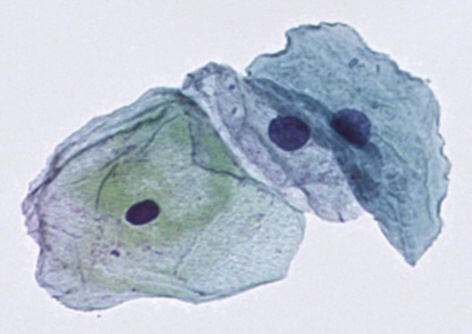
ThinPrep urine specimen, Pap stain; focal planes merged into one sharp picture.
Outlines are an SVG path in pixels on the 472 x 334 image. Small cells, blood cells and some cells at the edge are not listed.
- d="M287 32L281 51L262 55L246 68V81L253 98L269 114L299 125L313 142L340 162L357 203L370 213L404 260L415 264L441 233L443 223L440 207L449 195L453 160L442 152L444 140L440 135V110L434 90L422 78L407 74L396 67L387 54L367 48L349 25L322 24L317 28L303 26Z": superficial squamous epithelial cell
- d="M185 76L181 94L194 133V159L203 167L228 175H238L244 171L252 173L279 191L294 208L303 213L312 211L326 221L347 223L360 214L362 202L358 197V189L374 183L363 155L321 103L300 91L264 77L248 73L239 75L232 67L222 63H208Z": superficial squamous epithelial cell
- d="M306 215L284 192L245 173L233 150L218 133L206 109L184 92L170 87H154L134 104L98 117L69 136L64 143L59 144L44 173L32 181L29 195L22 201V213L28 235L40 243L36 280L41 288L56 300L78 311H102L129 299L141 297H173L196 305L213 299L232 297L262 283L284 279L304 239Z": superficial squamous epithelial cell
3 superficial squamous cells.